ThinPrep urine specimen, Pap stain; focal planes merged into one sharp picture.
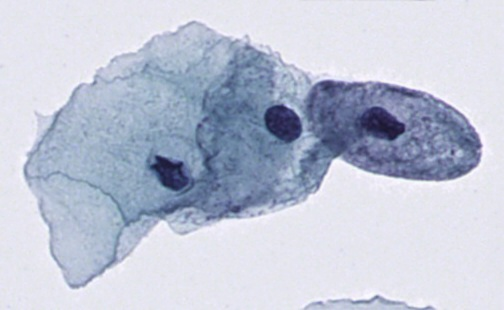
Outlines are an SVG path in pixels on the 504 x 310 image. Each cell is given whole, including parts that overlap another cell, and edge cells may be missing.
- d="M333 82L314 83L306 71L284 63L278 54L268 49H256L252 45L239 47L223 80L207 92L202 116L194 131V144L202 164V177L191 209L203 225H211L220 219H245L266 215L297 205L318 191L330 163L339 156L348 139V131L338 104V89Z": superficial squamous cell
- d="M305 108L306 119L318 135L324 151L331 157H342L346 163L362 171L412 181L439 183L466 175L475 168L481 158L482 141L468 119L457 109L423 91L378 81H324L314 85Z": superficial squamous cell
- d="M278 54L252 47L246 39L226 37L198 21H192L181 26L178 31L154 36L135 53L115 57L98 71L90 83L78 86L68 103L56 115L43 121L40 135L26 159L24 179L38 199L40 213L50 231V253L70 287L80 289L106 269L126 259L137 244L162 221L170 222L174 230L180 233H188L224 218L254 215L264 210L280 178L297 160L296 141L304 131L297 105L282 98L278 77L282 61Z": superficial squamous cell
3 superficial squamous cells.